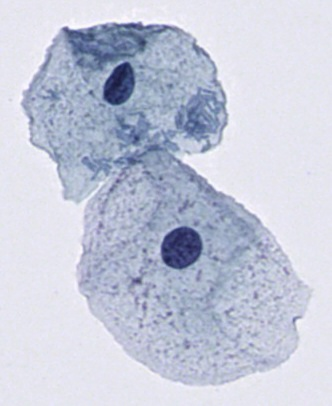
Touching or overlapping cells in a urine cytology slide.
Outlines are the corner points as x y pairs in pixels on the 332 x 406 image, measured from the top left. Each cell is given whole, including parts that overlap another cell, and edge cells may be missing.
Superficial squamous cell at [192 35 172 25 102 23 84 29 65 27 59 31 47 50 41 67 28 85 22 98 22 109 30 121 30 143 53 158 58 167 62 191 68 200 83 201 102 185 119 183 135 175 156 177 172 167 179 155 200 155 219 146 228 124 226 95 218 83 215 63]
Superficial squamous cell at [118 164 107 182 86 203 84 210 82 255 76 268 76 279 91 312 101 320 126 353 168 380 187 385 223 385 250 373 270 371 281 365 298 346 296 321 305 314 312 292 297 277 278 241 255 215 232 197 214 189 194 169 182 162 169 145 152 145]
In this view: 2 superficial squamous cells.